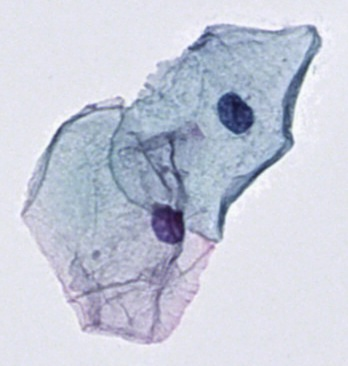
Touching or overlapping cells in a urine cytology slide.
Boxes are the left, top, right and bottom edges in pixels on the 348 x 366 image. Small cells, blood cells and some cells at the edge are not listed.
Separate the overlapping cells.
In this view: 2 superficial squamous cells.
Superficial squamous epithelial cell at left=108, top=23, right=322, bottom=243
Superficial squamous epithelial cell at left=20, top=97, right=217, bottom=345